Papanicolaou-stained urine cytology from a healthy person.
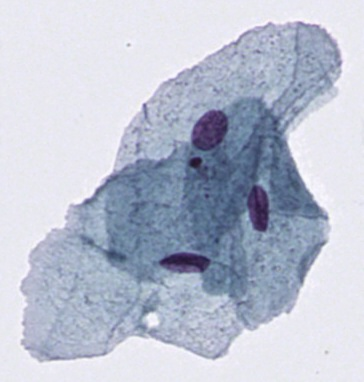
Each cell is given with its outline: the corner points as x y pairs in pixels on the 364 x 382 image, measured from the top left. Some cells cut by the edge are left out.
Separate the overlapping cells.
Cells identified: 3 superficial squamous cells.
1. Superficial squamous epithelial cell: [331 35 304 21 280 24 264 22 160 84 130 120 108 184 104 221 110 238 109 262 116 271 144 276 155 283 161 283 203 259 223 241 225 235 252 208 262 180 278 165 284 146 299 122 310 112 339 95 336 80 343 68 343 57]
2. Superficial squamous epithelial cell: [243 97 231 101 212 118 189 154 183 196 183 221 193 256 202 270 206 293 229 296 244 327 254 331 265 328 294 309 299 290 328 241 330 220 328 210 306 189 293 162 287 120 275 115 264 98]
3. Superficial squamous epithelial cell: [220 145 202 138 191 139 178 146 165 159 141 159 119 172 108 174 91 197 82 204 73 203 69 206 64 226 49 231 31 252 32 268 22 282 27 297 22 346 35 363 45 366 74 359 106 357 127 337 158 341 210 361 221 361 227 357 230 346 246 329 242 296 248 284 249 261 243 242 240 210 232 196 232 167]